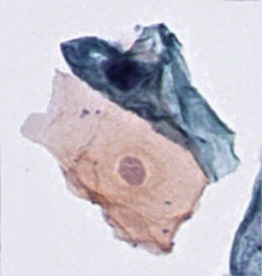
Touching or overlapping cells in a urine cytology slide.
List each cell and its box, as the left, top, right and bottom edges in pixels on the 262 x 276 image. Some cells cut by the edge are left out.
1. Superficial squamous cell: left=59, top=23, right=240, bottom=185
2. Superficial squamous cell: left=20, top=70, right=210, bottom=257
2 superficial squamous cells.